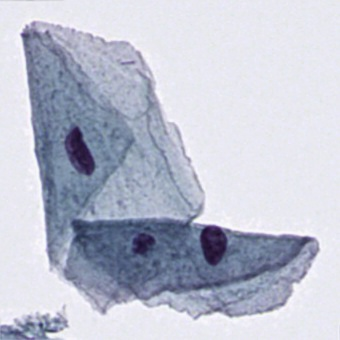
Touching or overlapping cells in a urine cytology slide.
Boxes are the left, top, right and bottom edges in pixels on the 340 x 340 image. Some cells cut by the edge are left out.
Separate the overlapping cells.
In this view: 2 superficial squamous cells.
- left=19, top=21, right=204, bottom=310: superficial squamous cell
- left=64, top=218, right=320, bottom=318: superficial squamous cell